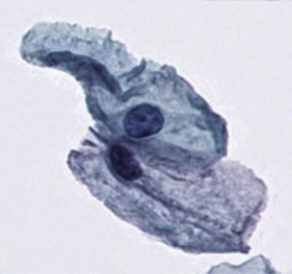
Papanicolaou-stained urine cytology from a healthy person.
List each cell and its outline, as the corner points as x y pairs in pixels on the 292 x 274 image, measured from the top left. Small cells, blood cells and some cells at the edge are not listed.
Superficial squamous cell at [24 35 20 45 22 59 30 65 50 67 72 75 84 87 86 105 95 119 96 131 107 143 126 145 146 166 174 177 197 177 225 155 228 149 228 128 225 120 213 112 194 87 167 65 156 65 148 59 136 59 109 30 102 27 82 27 73 23 42 23]
Superficial squamous cell at [69 153 68 167 79 182 87 186 114 215 136 225 166 245 187 253 249 254 250 236 268 205 268 188 259 176 242 164 228 159 213 161 202 153 181 149 161 139 136 141 126 137 110 137 98 125 85 134 78 148]
2 superficial squamous cells.